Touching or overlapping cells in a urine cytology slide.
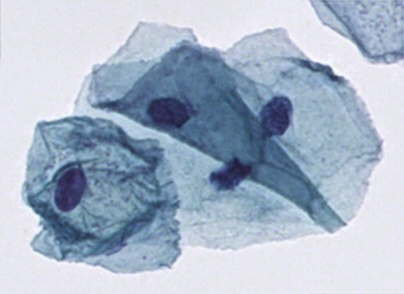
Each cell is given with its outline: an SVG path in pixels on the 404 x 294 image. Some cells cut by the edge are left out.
Superficial squamous epithelial cell at d="M148 18L137 24L76 90L71 104V122L77 155L91 178L113 190L126 193L145 192L187 206L216 202L253 177L293 141L289 108L276 95L251 86L243 74L228 68L222 62L216 47L193 27Z"
Superficial squamous epithelial cell at d="M284 27L219 42L195 56L183 59L179 66L178 79L189 104V118L173 135L156 182L154 201L156 213L168 233L189 246L257 249L304 237L339 235L348 226L373 188L369 190L373 171L389 154L387 138L365 111L354 89L334 70L301 50Z"
Superficial squamous epithelial cell at d="M40 121L34 129V141L28 153L26 181L21 189L22 199L42 218V229L35 237L32 249L59 261L89 263L115 271H153L171 266L182 251L176 226L178 197L158 140L150 137H133L106 119L74 115L56 121Z"
In this view: 3 superficial squamous cells.